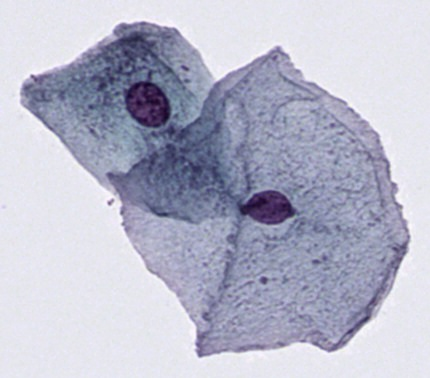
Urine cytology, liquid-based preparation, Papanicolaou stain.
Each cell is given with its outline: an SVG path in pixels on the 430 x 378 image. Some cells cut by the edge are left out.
Superficial squamous epithelial cell at d="M25 79L19 93L22 105L57 135L75 159L104 188L119 195L123 201L165 217L191 223L207 220L232 207L233 170L229 161L225 97L195 47L177 30L147 21L123 23L117 26L110 36L73 62Z"
Superficial squamous epithelial cell at d="M277 47L214 84L201 114L193 125L177 135L171 144L134 164L115 182V191L123 201V229L141 255L145 267L177 295L197 330L195 353L201 357L216 353L273 351L302 341L312 343L323 351H335L345 347L355 333L367 325L381 309L409 247V230L403 211L395 201L397 187L391 179L389 163L379 135L348 104L309 83L286 53Z"
2 superficial squamous cells.